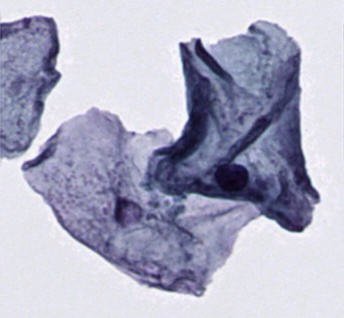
Urine cytology, liquid-based preparation, Papanicolaou stain.
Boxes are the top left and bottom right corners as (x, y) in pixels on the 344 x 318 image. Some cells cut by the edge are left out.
- (148, 21), (320, 233): superficial squamous epithelial cell
- (22, 107), (258, 297): superficial squamous epithelial cell
2 superficial squamous cells.